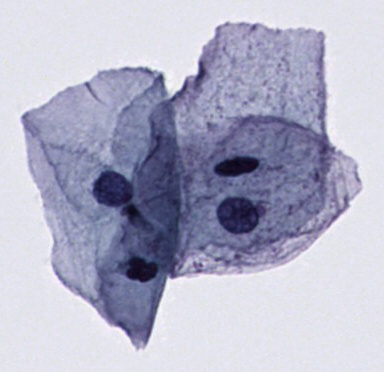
ThinPrep urine specimen, Pap stain; focal planes merged into one sharp picture.
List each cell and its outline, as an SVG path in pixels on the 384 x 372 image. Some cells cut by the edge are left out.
- d="M320 30H278L247 22L223 24L203 48L197 72L185 78L180 92L170 100H152L144 104L142 123L146 147L134 169V214L148 232L147 252L171 276H231L281 266L306 250L333 221L345 213L353 198L360 194L362 184L356 162L334 148L326 135V38Z": superficial squamous epithelial cell
- d="M132 67L106 70L96 74L92 80L62 90L42 107L34 108L23 115L22 126L26 136L28 170L40 188L44 201V216L54 238L53 270L66 288L92 304L104 320L123 330L132 344L142 350L150 338L166 278L178 251V219L182 192L176 113L168 98L164 76L152 68Z": superficial squamous epithelial cell
- d="M336 145L323 136L264 116L239 117L227 126L175 135L158 144L140 163L134 185L138 227L148 258L162 272L179 278L220 275L249 269L270 260L281 251L293 234H298L317 219L326 201L336 159Z": superficial squamous epithelial cell
In this view: 3 superficial squamous cells.